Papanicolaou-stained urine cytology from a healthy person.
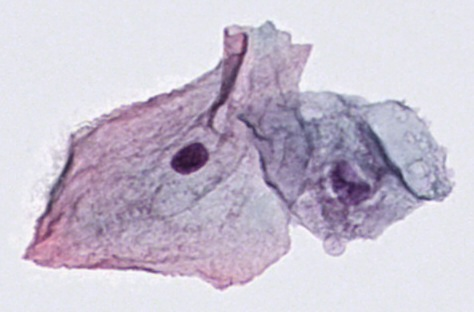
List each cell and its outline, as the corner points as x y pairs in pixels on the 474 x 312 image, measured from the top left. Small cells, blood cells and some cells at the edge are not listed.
- [310 45 295 43 290 35 267 23 249 33 242 48 225 50 225 57 211 72 183 88 142 102 119 106 91 122 79 125 69 140 65 167 47 193 45 208 35 222 32 240 23 254 24 258 45 268 139 270 164 276 193 276 220 290 242 286 256 279 291 248 291 208 305 188 313 156 313 140 301 114 297 88 311 52]: superficial squamous cell
- [237 108 240 120 251 130 265 182 286 207 290 220 321 240 375 240 385 229 417 210 423 202 447 197 455 184 455 178 447 166 447 150 433 140 422 117 397 100 371 104 359 96 293 90 265 100 245 103]: superficial squamous cell
2 superficial squamous cells.